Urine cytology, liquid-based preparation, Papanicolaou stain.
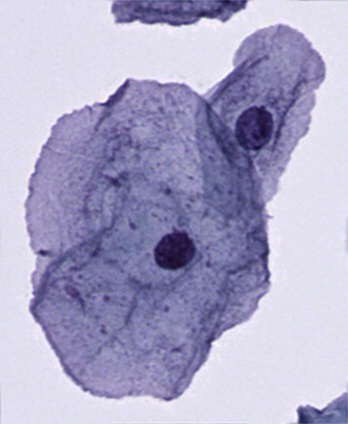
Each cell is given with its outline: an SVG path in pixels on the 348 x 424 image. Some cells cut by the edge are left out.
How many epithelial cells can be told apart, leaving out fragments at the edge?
Cells identified: 2 superficial squamous cells.
1. Superficial squamous cell: d="M285 24L263 28L244 40L234 54L233 72L209 90L196 111V148L204 196L210 208L227 218H244L255 214L276 196L290 154L310 128L312 110L316 105V88L322 84L326 67L323 58L307 38Z"
2. Superficial squamous cell: d="M128 80L106 103L81 108L58 120L40 151L36 168L28 181V196L24 205L30 246L38 260L32 275L34 295L30 300V312L43 329L47 342L59 358L67 377L84 392L98 398L152 396L159 400H174L188 388L198 368L206 362L210 344L222 332L251 317L262 296L271 288L268 270V218L264 209L268 196L246 148L192 88L178 82L162 84L154 80Z"